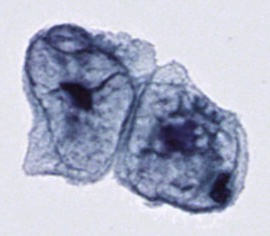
Urine cytology, liquid-based preparation, Papanicolaou stain.
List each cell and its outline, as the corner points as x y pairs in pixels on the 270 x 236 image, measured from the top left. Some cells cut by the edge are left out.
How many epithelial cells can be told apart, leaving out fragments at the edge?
2 superficial squamous cells.
1. Superficial squamous cell: [57 24 35 32 25 52 23 90 33 110 33 126 29 132 23 172 31 176 59 176 73 186 86 186 103 179 115 166 115 160 127 143 127 136 140 112 146 88 153 78 157 67 155 48 147 41 134 38 126 32 87 30 75 24]
2. Superficial squamous cell: [169 62 159 66 151 74 133 101 117 144 113 177 148 206 171 206 191 214 223 211 241 196 249 170 247 135 236 115 214 105 192 83 183 64]